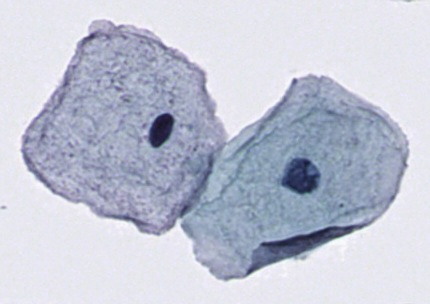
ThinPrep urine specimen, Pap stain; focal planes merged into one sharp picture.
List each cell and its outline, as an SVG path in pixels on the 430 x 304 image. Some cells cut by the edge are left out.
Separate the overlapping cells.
Cells identified: 2 superficial squamous cells.
1. Superficial squamous epithelial cell: d="M103 20L95 24L89 36L77 44L61 84L23 135L21 154L29 172L63 199L88 206L102 218L127 220L139 232L158 236L169 232L200 202L213 166L227 144L226 128L217 115L215 100L207 90V74L202 67L188 59L183 52L164 45L153 32L131 24L113 26Z"
2. Superficial squamous epithelial cell: d="M399 126L381 109L349 93L329 76H303L293 80L282 101L259 121L227 140L194 174L181 226L193 242V254L198 262L216 279L232 282L249 275L257 268L309 254L329 241L342 238L373 223L385 213L396 198L407 167L409 142Z"